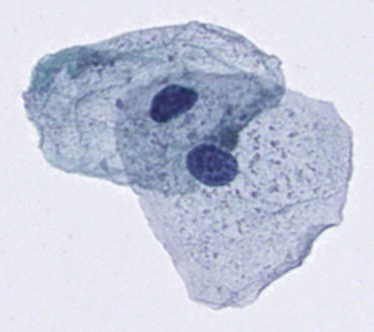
Papanicolaou-stained urine cytology from a healthy person.
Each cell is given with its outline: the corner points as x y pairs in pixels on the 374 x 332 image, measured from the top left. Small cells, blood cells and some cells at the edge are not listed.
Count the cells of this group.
Cells identified: 2 superficial squamous cells.
- [281 61 277 56 261 52 255 44 237 32 215 24 185 22 175 26 145 28 113 36 95 44 73 46 43 56 32 72 29 86 23 94 25 113 39 134 39 146 49 164 59 170 129 186 139 194 177 192 195 183 219 186 228 180 233 170 235 147 244 127 275 106 285 92]: superficial squamous cell
- [331 102 313 100 283 86 258 80 247 82 230 92 217 85 194 92 171 88 160 92 144 106 126 115 119 124 119 152 131 178 131 185 139 195 139 202 151 230 168 251 193 302 215 310 251 305 273 280 281 278 285 272 295 269 307 260 313 244 321 234 341 224 347 188 353 173 353 134]: superficial squamous cell